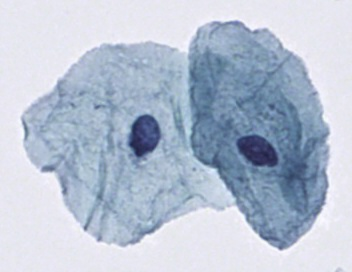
Urine cytology, liquid-based preparation, Papanicolaou stain.
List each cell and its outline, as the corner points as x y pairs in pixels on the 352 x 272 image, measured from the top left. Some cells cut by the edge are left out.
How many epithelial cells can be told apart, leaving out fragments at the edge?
Cells identified: 2 superficial squamous cells.
- [210 22 199 27 188 51 188 90 192 105 191 150 199 161 217 172 236 198 236 204 255 233 277 249 286 250 309 231 324 207 328 192 326 168 330 160 330 130 322 115 322 103 308 78 304 62 285 49 268 28 252 30 240 20]: superficial squamous cell
- [154 42 104 44 90 50 63 75 51 93 28 107 22 116 24 148 28 158 41 171 57 175 63 200 76 220 90 236 106 244 132 246 168 221 200 208 224 210 233 204 237 188 244 178 242 161 236 149 234 116 230 106 220 96 217 80 209 72 194 66 182 51]: superficial squamous cell